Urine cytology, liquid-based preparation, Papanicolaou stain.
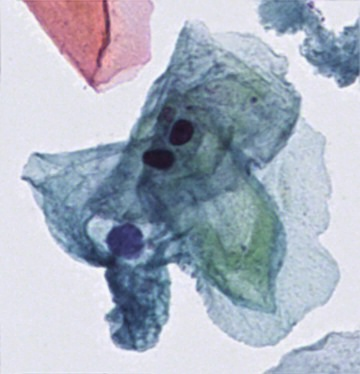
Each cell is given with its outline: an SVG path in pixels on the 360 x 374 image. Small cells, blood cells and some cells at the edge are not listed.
Superficial squamous epithelial cell at d="M286 59L243 31L230 29L211 32L198 20L188 21L180 32L169 67L152 84L139 118L120 151L114 171L93 193L88 211L104 213L126 222L163 224L176 218L198 200L237 189L256 168L267 166L283 149L300 106V95L287 82Z"
Superficial squamous epithelial cell at d="M198 43L188 63L172 80L157 106L156 121L139 180L138 195L172 262L185 278L195 281L198 295L220 330L240 342L265 347L274 344L301 319L322 306L332 296L336 287L338 272L331 264L330 256L319 238L328 228L327 204L330 190L326 175L327 136L323 130L320 134L305 126L296 111L250 65L215 47Z"
Superficial squamous epithelial cell at d="M177 90L171 91L157 128L146 140L67 156L37 151L30 155L20 176L26 190L35 198L51 234L65 255L74 262L96 264L104 270L112 301L105 317L110 340L118 349L130 354H145L152 350L159 342L161 331L168 325L171 313V278L166 268L167 264H175L185 272L203 279L236 302L274 312L273 285L287 255L286 230L268 196L265 184L254 175L248 158L236 146L232 126L219 115L208 112Z"
In this view: 3 superficial squamous cells.